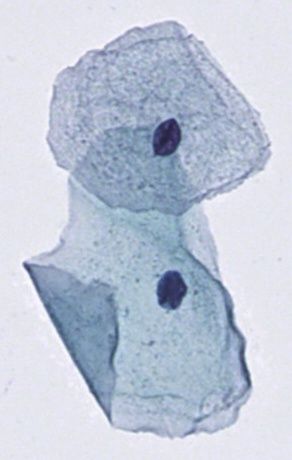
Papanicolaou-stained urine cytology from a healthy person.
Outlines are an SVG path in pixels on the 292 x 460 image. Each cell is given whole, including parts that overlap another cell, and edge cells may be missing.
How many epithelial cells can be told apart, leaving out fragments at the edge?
In this view: 2 superficial squamous cells.
1. Superficial squamous cell: d="M172 20L132 28L103 49L88 51L78 63L58 74L54 82L48 127V144L52 155L76 184L113 208L134 212L158 210L179 216L199 205L202 200L236 189L246 178L259 173L272 154L270 140L258 112L224 75L210 50L197 37L188 33L182 24Z"
2. Superficial squamous cell: d="M114 128L94 142L70 173L68 222L60 234L59 242L50 251L25 261V270L35 284L92 396L98 400L113 427L126 432H148L167 438H183L197 432H217L236 422L240 409L252 392V380L244 360L246 341L237 328L234 304L219 276L218 253L208 220L200 208V198L192 190L179 157L171 145L148 130Z"